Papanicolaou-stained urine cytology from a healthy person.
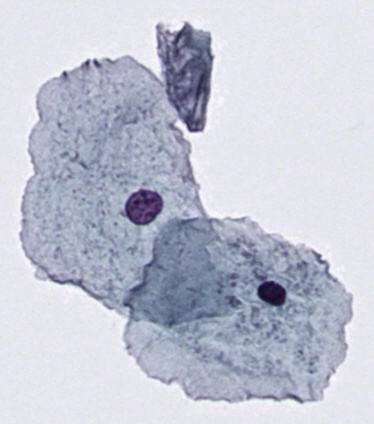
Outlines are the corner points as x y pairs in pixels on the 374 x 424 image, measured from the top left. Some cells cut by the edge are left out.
1. Superficial squamous cell: [159 22 157 55 161 62 161 78 167 96 188 130 197 134 206 125 207 106 211 95 211 34 192 24 185 24 175 30]
2. Superficial squamous cell: [90 60 77 69 57 75 43 84 37 92 39 121 29 135 29 156 33 175 27 180 21 200 21 246 25 256 34 264 39 279 57 284 73 284 111 310 121 312 129 318 140 318 159 324 176 324 181 320 210 314 217 305 213 260 209 252 215 236 215 224 201 204 199 185 191 166 191 143 177 124 177 112 160 80 134 58 123 56 113 60]
3. Superficial squamous cell: [166 227 157 240 153 262 141 284 130 294 125 307 127 322 123 328 123 343 139 368 161 383 175 384 183 388 191 400 199 402 319 402 331 377 347 355 345 327 353 316 353 300 342 283 330 272 327 260 307 246 297 246 281 236 266 233 247 216 217 220 209 216 199 216 176 221]
Cells identified: 3 superficial squamous cells.